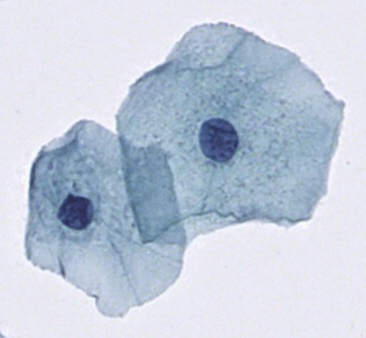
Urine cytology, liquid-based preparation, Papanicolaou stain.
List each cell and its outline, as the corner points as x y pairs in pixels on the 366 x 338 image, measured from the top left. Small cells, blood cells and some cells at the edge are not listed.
- [295 54 283 47 267 43 235 25 205 23 188 31 163 65 155 67 134 83 127 99 119 107 115 126 127 192 137 227 145 240 185 245 192 237 246 221 288 227 306 221 313 215 315 205 327 189 329 165 337 148 345 109 337 98 326 92 321 79]: superficial squamous epithelial cell
- [81 119 68 132 44 145 33 161 29 181 25 254 33 265 53 271 89 294 103 315 123 317 134 306 159 297 175 283 181 274 183 251 189 236 181 225 181 209 165 155 155 147 143 147 125 141 93 120]: superficial squamous epithelial cell
Cells identified: 2 superficial squamous cells.